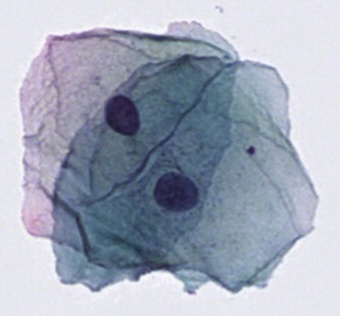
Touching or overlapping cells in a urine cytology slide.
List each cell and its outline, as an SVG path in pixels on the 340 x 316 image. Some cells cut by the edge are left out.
1. Superficial squamous epithelial cell: d="M234 46L200 22H174L168 33L162 35L130 30H101L78 35L47 36L29 65L21 91L22 113L27 133V156L23 172L25 192L21 200V218L25 230L29 234L67 245L96 266L155 263L186 233L195 232L218 167L231 146L229 112L237 88V52Z"
2. Superficial squamous epithelial cell: d="M278 69L250 60L225 62L218 57L183 55L173 61L154 62L142 66L120 82L107 101L79 127L72 139V149L55 178L51 200L54 225L52 251L55 273L61 286L85 285L92 291L105 292L128 282H137L149 272H169L184 281V291L195 294L210 283L230 294H239L244 289L253 287L257 290L267 287L285 255L296 243L306 238L307 232L316 228V204L319 200V191L307 174L290 134L289 86L281 79Z"
Cells identified: 2 superficial squamous cells.